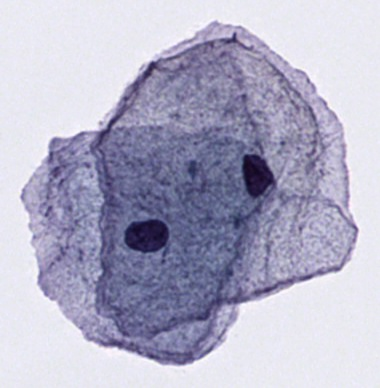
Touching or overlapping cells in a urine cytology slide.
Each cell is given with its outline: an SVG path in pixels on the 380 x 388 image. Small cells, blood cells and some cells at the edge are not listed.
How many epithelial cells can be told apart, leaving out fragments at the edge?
Cells identified: 2 superficial squamous cells.
1. Superficial squamous cell: d="M244 28L214 22L188 40L159 53L143 66L134 82L126 88L105 117L102 131L94 137L92 150L96 175L106 199L102 216L104 272L100 304L131 336L162 330L186 318L200 316L216 304H242L281 292L294 283L334 273L345 266L354 250L358 228L348 214L350 181L342 125L302 70L283 61L261 39Z"
2. Superficial squamous cell: d="M54 139L51 141L47 158L37 167L22 192V204L30 215L32 247L38 258V288L59 304L64 315L76 324L84 336L99 346L127 350L170 366H183L196 361L223 343L238 317V306L230 296L234 273L252 242L262 211L274 191V178L267 166L245 145L224 134H194L142 126L117 128L106 132H84L72 138Z"